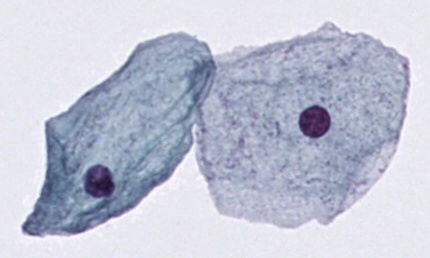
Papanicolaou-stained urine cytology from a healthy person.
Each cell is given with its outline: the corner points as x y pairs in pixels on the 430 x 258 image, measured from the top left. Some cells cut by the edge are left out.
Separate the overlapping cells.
2 superficial squamous cells.
- [408 60 371 35 343 33 335 24 327 23 313 33 286 41 275 41 262 47 237 46 197 67 189 81 195 121 195 157 200 171 207 179 209 193 217 211 225 217 296 229 310 220 317 220 325 225 349 209 376 184 396 153 405 120 411 81]: superficial squamous cell
- [207 44 181 31 144 41 133 49 124 65 111 77 85 93 69 111 51 118 46 123 47 176 37 205 21 229 25 235 75 235 91 230 132 210 149 191 173 175 193 145 193 123 197 118 198 107 213 84 215 61]: superficial squamous cell